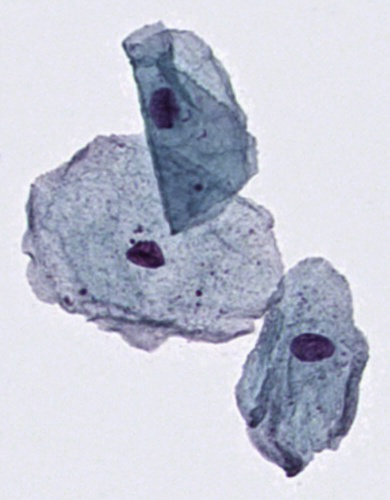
ThinPrep urine specimen, Pap stain; focal planes merged into one sharp picture.
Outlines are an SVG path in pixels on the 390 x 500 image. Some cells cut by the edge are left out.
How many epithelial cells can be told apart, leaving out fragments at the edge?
Cells identified: 3 superficial squamous cells.
1. Superficial squamous cell: d="M153 22L128 35L121 46L133 67L139 108L145 125V142L159 182L167 220L177 230H189L218 215L225 204L254 177L259 169V145L254 135L247 130V119L233 94L225 66L216 59L208 45L197 34L187 30H170L160 22Z"
2. Superficial squamous cell: d="M34 181L27 202L28 227L21 242V248L29 259L27 279L33 292L43 302H52L71 314L83 315L103 331L120 334L132 346L152 352L168 338L218 343L245 336L254 330L256 319L274 309L283 294L285 265L278 250L273 230L275 220L270 211L260 204L238 196L225 180L173 146L152 145L139 136L108 134L95 137L72 159Z"
3. Superficial squamous cell: d="M319 257L301 260L279 282L277 291L267 306L257 345L245 359L243 374L235 388L237 408L247 424V435L251 443L289 476H297L318 452H335L339 448L356 416L361 377L369 358L367 338L354 323L351 288L332 265Z"